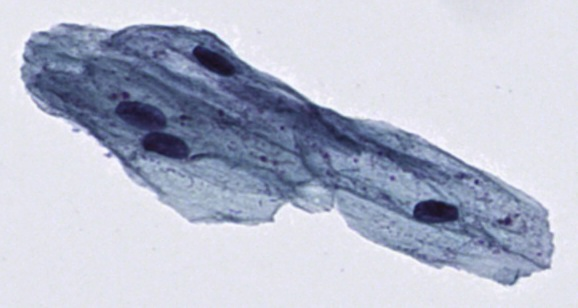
Urine cytology, liquid-based preparation, Papanicolaou stain.
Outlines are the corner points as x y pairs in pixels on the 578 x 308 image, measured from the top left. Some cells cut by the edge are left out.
- [94 44 112 70 129 104 163 126 219 144 299 158 342 173 352 172 355 157 352 135 338 118 312 96 300 93 296 86 277 83 265 70 239 55 230 44 209 30 199 26 171 23 139 23 119 28]: superficial squamous epithelial cell
- [25 40 21 54 21 75 28 92 54 117 90 138 140 176 165 208 181 218 213 226 268 225 277 219 277 210 288 204 295 214 307 211 327 211 340 201 340 175 333 165 314 151 260 126 223 100 163 73 156 67 144 47 124 31 108 25 52 22 39 27]: superficial squamous epithelial cell
- [327 113 319 129 320 142 315 156 315 169 319 180 334 192 335 205 352 229 375 244 407 254 428 266 465 270 506 286 549 268 555 243 547 211 537 201 497 177 465 164 425 138 379 120 353 120 337 113]: superficial squamous epithelial cell
3 superficial squamous cells.